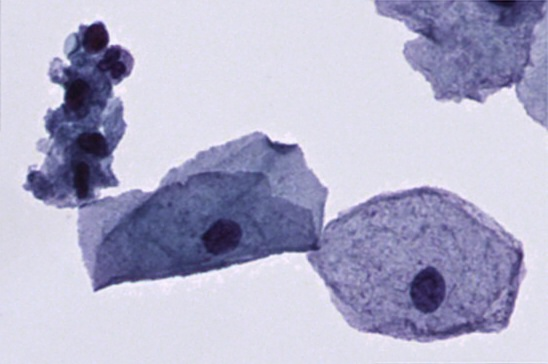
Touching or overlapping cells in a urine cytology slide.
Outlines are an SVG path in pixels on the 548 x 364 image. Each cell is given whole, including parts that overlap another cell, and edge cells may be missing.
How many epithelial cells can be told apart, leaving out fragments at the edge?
In this view: 2 superficial squamous cells.
Superficial squamous epithelial cell at d="M328 192L316 174L308 168L304 155L296 144L270 140L263 132L244 134L222 146L198 152L184 165L174 167L164 176L159 188L150 194L140 190H128L123 194L100 198L84 205L78 214V241L86 272L92 286L101 290L122 282L158 280L170 276L210 272L278 252H312L322 241V210Z"
Superficial squamous epithelial cell at d="M308 252L309 264L319 273L329 289L334 306L352 328L418 342H437L472 332H498L504 329L510 321L519 286L526 276L523 247L496 220L454 192L430 186L384 192L346 210L325 225L318 243Z"